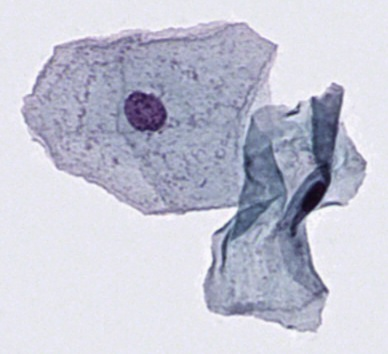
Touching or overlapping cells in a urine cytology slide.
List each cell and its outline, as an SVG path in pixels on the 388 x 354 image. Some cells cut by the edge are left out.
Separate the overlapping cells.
Cells identified: 2 superficial squamous cells.
- d="M278 49L272 41L259 36L246 23L225 21L203 23L186 29H132L106 37H86L62 43L52 52L41 69L31 94L23 101L22 115L32 139L45 148L60 171L77 175L100 186L143 213L181 215L191 211L238 206L242 204L250 185L274 173L270 142L258 126L256 117L270 105L268 79Z": superficial squamous epithelial cell
- d="M334 83L321 95L297 105H267L253 115L242 153L246 181L239 211L214 233L210 240L212 264L204 279V301L212 313L258 317L302 333H314L320 329L328 290L312 263L304 223L307 216L324 205L344 207L350 203L366 175L364 157L356 149L340 121V109L344 100V88Z": superficial squamous epithelial cell